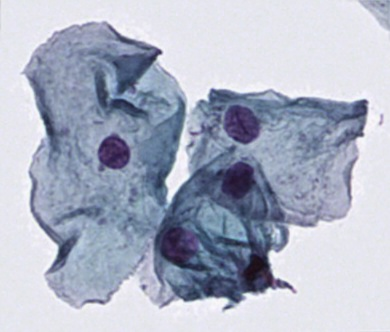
ThinPrep urine specimen, Pap stain; focal planes merged into one sharp picture.
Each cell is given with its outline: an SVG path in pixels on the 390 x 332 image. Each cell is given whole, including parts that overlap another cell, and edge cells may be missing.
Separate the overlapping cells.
3 superficial squamous cells.
1. Superficial squamous cell: d="M104 22H88L55 33L33 52L25 68L26 79L33 86L37 108L47 130L46 138L37 146L29 168V206L39 226L61 247V254L45 272V279L49 288L74 308L87 304L108 303L129 276L144 269L153 239L165 218L167 177L177 158L187 114L185 94L174 77L158 62L160 50L155 46L123 38Z"
2. Superficial squamous cell: d="M192 106L183 123V144L191 170L207 184L214 199L235 212L245 223L253 228L289 224L313 228L321 222H333L347 216L353 202L351 174L359 157L357 142L363 134L369 110L365 100H291L273 90L242 93L213 88L206 99Z"
3. Superficial squamous cell: d="M247 158L209 166L195 172L174 195L157 230L153 245L154 272L173 296L187 302L219 298L231 304H239L245 294H261L269 288L291 289L285 280L273 278L269 255L285 247L289 241L285 214L269 190L261 168Z"